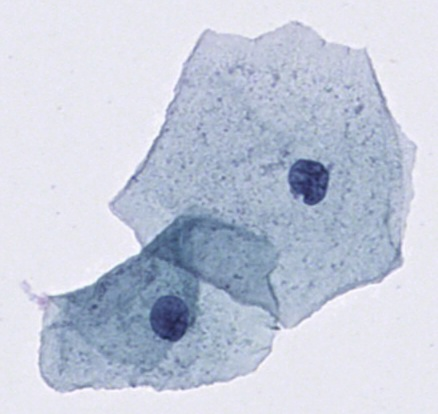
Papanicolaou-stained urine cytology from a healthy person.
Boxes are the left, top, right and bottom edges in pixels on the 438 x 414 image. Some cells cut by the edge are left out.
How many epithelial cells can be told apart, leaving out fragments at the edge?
In this view: 2 superficial squamous cells.
- left=109, top=21, right=417, bottom=329: superficial squamous epithelial cell
- left=35, top=211, right=281, bottom=393: superficial squamous epithelial cell